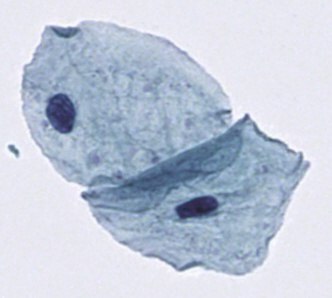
Papanicolaou-stained urine cytology from a healthy person.
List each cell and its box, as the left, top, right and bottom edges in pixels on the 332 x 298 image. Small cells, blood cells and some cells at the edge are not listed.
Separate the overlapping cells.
In this view: 2 superficial squamous cells.
Superficial squamous cells: left=20, top=21, right=243, bottom=192; left=82, top=117, right=310, bottom=275